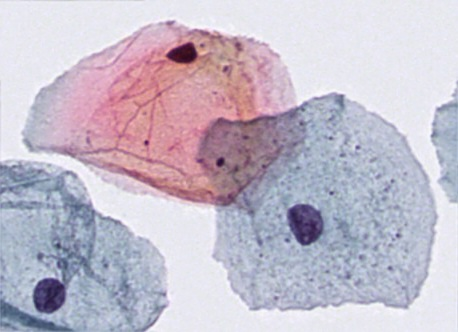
Urine cytology, liquid-based preparation, Papanicolaou stain.
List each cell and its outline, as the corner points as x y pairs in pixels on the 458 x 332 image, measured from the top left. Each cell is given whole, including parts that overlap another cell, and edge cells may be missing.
1. Superficial squamous epithelial cell: [28 114 22 142 32 153 72 156 103 183 123 192 154 196 177 205 234 211 242 215 249 215 261 209 275 185 307 146 305 121 296 108 294 86 288 68 278 53 257 40 227 36 215 31 187 30 174 21 147 26 112 48 84 58 72 70 43 86]
2. Superficial squamous epithelial cell: [392 124 339 94 328 94 312 98 281 115 267 116 251 122 225 122 208 131 201 146 201 159 213 187 213 206 217 210 217 234 213 256 225 266 229 284 251 310 313 310 323 306 383 304 392 308 405 308 413 304 427 278 435 240 437 210 428 177 413 156 403 134]
2 superficial squamous cells.